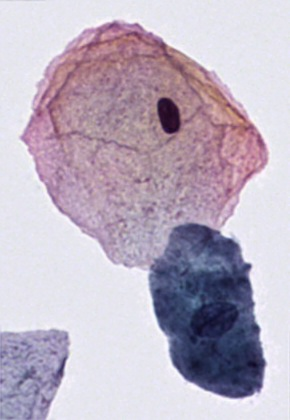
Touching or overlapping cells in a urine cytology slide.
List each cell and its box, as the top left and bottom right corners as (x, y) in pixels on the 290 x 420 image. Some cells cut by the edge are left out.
1. Superficial squamous epithelial cell: (21, 20), (269, 268)
2. Superficial squamous epithelial cell: (149, 224), (267, 398)
2 superficial squamous cells.